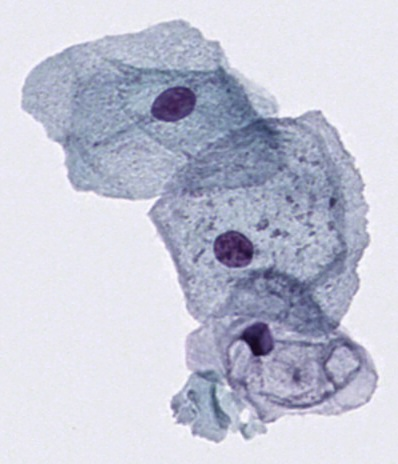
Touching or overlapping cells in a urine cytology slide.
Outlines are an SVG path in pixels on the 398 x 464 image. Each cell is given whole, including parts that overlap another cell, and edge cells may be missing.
- d="M277 102L270 93L231 69L218 43L204 37L185 20L163 22L142 32L109 36L67 48L34 67L25 81L21 96L23 109L41 122L51 139L63 146L68 178L76 190L93 192L106 198L129 200H186L217 188L243 190L269 182L287 163L291 152L285 124L277 114Z": superficial squamous epithelial cell
- d="M320 111L309 110L296 118H263L217 141L180 169L160 199L151 206L149 218L175 264L177 278L185 294V305L190 314L201 322L232 316L265 322L298 334L323 336L336 328L359 288L358 262L370 243L367 232V200L363 196V180L353 156L344 149L338 132Z": superficial squamous epithelial cell
- d="M185 341V363L190 371L229 384L232 392L250 405L263 424L275 422L285 412H307L325 416L345 414L370 401L377 387V369L369 352L355 342L349 332L339 327V322L321 306L317 295L307 284L291 274L273 268H252L241 272L221 302Z": superficial squamous epithelial cell
Cells identified: 3 superficial squamous cells.